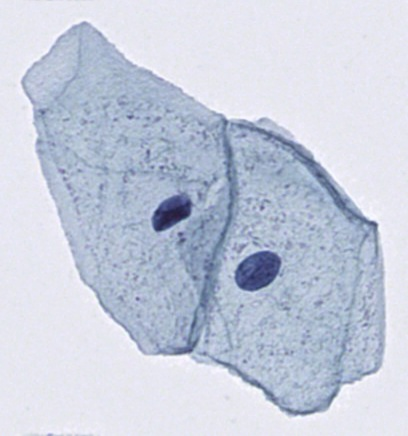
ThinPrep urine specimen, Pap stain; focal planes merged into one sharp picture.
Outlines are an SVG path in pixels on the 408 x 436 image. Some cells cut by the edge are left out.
Superficial squamous cell at d="M83 22L63 33L51 51L30 68L22 80V87L34 104V125L38 130L36 150L42 174L56 203L78 273L83 282L95 292L106 313L128 332L144 353L150 356L188 354L199 340L210 308L212 284L221 270L228 234L238 209V176L230 144V122L172 83L128 62L92 24Z"
Superficial squamous cell at d="M230 120L224 127V184L215 199L191 215L180 226L178 247L183 266L198 284L200 291L190 354L192 360L198 364L222 366L247 384L256 386L270 402L291 416L317 414L332 404L342 384L376 373L383 362L386 344L384 259L376 222L366 219L359 213L333 177L306 148L294 140L288 130L266 118L255 122Z"
2 superficial squamous cells.